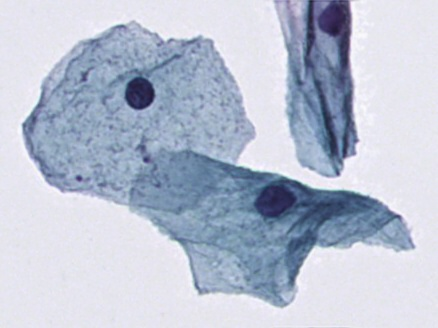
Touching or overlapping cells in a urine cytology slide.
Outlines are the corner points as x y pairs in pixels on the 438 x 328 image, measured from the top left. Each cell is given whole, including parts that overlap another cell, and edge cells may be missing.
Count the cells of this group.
2 superficial squamous cells.
Superficial squamous cell at [81 40 49 72 42 84 39 104 23 122 23 141 28 154 46 181 61 191 78 192 126 204 135 212 185 212 217 188 226 172 239 160 243 148 255 137 255 130 245 116 239 86 215 50 215 44 205 36 189 40 165 40 135 21 113 26 95 38]
Superficial squamous cell at [129 198 129 206 135 214 153 222 160 231 184 247 191 264 193 288 203 296 255 296 278 308 285 308 297 295 297 274 301 265 317 246 340 250 356 243 384 246 394 250 411 250 415 246 406 221 369 196 345 190 316 190 281 174 249 170 236 164 213 160 197 152 171 152 155 156 135 180]